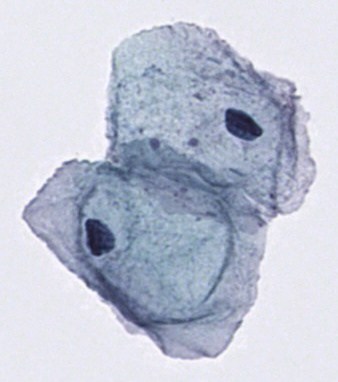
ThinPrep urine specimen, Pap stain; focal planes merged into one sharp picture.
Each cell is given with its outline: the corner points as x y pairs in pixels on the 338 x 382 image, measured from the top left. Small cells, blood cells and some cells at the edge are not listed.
- [115 47 111 58 105 109 105 131 109 139 107 159 114 168 141 185 156 206 170 215 219 219 240 231 248 231 265 224 273 217 297 211 313 184 317 168 311 156 309 115 300 103 293 82 257 70 215 31 185 21 145 29]: superficial squamous cell
- [62 164 22 213 32 232 47 243 68 270 83 279 115 311 126 332 147 335 162 352 173 359 212 359 220 356 229 347 233 335 257 300 259 292 259 269 267 244 267 219 251 199 240 189 221 180 187 155 152 139 136 139 112 145 104 161 75 159]: superficial squamous cell
Cells identified: 2 superficial squamous cells.